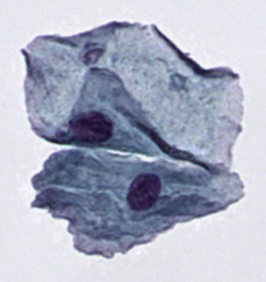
Papanicolaou-stained urine cytology from a healthy person.
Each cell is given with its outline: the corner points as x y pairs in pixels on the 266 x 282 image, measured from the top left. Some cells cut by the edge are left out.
1. Superficial squamous cell: [26 46 25 103 31 127 43 139 57 145 107 147 143 155 159 153 173 161 203 167 213 173 228 171 231 165 231 149 239 137 243 117 243 90 239 75 227 67 200 66 155 26 142 23 112 21 75 35 43 35 33 39]
2. Superficial squamous cell: [31 179 31 185 38 192 33 208 46 211 59 221 65 221 77 250 86 255 107 259 130 251 133 247 150 243 187 221 219 213 245 194 241 177 233 171 221 171 182 157 161 157 156 161 144 161 132 155 83 147 55 152]
Cells identified: 2 superficial squamous cells.